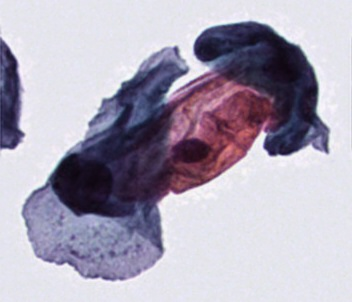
ThinPrep urine specimen, Pap stain; focal planes merged into one sharp picture.
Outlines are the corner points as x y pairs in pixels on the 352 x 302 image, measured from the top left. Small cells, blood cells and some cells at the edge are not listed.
- [290 47 279 44 229 58 210 66 172 89 158 107 145 137 128 153 114 173 111 188 128 203 160 204 170 201 175 195 179 198 189 196 238 164 262 136 279 111 282 101 295 86 295 60]: superficial squamous cell
- [176 47 165 47 146 59 135 77 103 102 88 125 87 141 68 151 52 171 48 187 74 212 82 215 121 217 131 213 136 207 158 202 168 195 166 156 174 124 174 111 168 100 168 93 172 83 186 70 186 61]: superficial squamous cell
- [171 104 163 106 138 127 87 141 74 148 56 165 48 183 28 197 22 207 22 217 30 244 41 260 70 265 79 274 90 279 99 277 109 281 127 281 152 267 162 257 162 224 156 205 171 191 170 133 174 124 174 110]: superficial squamous cell
Cells identified: 3 superficial squamous cells.